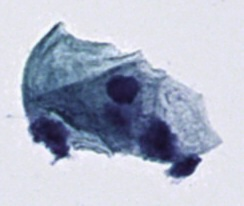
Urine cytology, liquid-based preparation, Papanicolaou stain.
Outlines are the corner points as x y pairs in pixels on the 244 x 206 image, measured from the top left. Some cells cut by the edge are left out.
- [52 24 34 49 24 74 22 99 31 129 35 135 54 146 66 149 87 148 109 157 133 155 134 116 150 81 148 56 140 51 125 52 107 43 78 39 70 33 63 21]: superficial squamous epithelial cell
- [167 73 161 68 148 66 141 60 131 60 73 85 46 91 32 98 39 106 75 131 93 135 115 154 131 155 147 143 151 110]: superficial squamous epithelial cell
Cells identified: 2 superficial squamous cells.